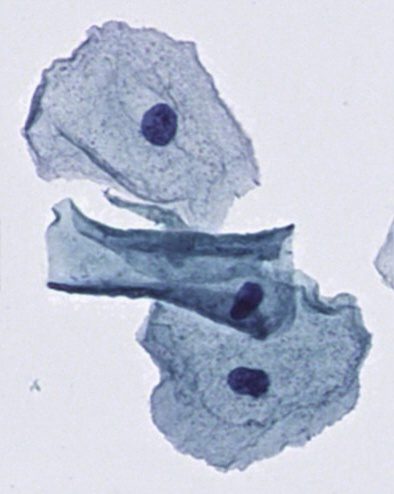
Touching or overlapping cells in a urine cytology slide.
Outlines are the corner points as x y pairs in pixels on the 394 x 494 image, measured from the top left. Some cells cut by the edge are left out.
Superficial squamous epithelial cell at [91 28 74 54 67 58 55 59 43 71 32 99 29 118 21 130 39 176 45 181 89 179 105 187 116 187 146 205 157 208 159 213 153 218 153 224 169 232 217 233 235 199 259 185 261 173 252 141 229 107 220 99 211 75 199 62 196 46 191 41 171 39 150 27 134 29 123 21 110 21]
Superficial squamous epithelial cell at [54 207 53 221 45 233 49 258 47 285 53 291 77 295 120 295 132 299 153 299 198 313 256 339 269 339 289 329 299 307 297 281 300 273 294 267 291 256 293 227 278 227 247 235 210 235 179 228 160 231 125 229 92 220 67 199 58 202]
Superficial squamous epithelial cell at [352 293 343 291 333 298 323 299 318 294 316 282 305 271 269 271 249 260 238 261 210 276 179 274 169 278 159 290 152 310 138 328 138 339 152 355 160 371 160 382 151 397 150 408 153 420 163 436 182 455 205 461 227 476 244 475 256 464 279 457 288 449 305 448 318 432 335 425 352 412 361 398 361 374 373 347 373 337 365 326 358 301]
3 superficial squamous cells.